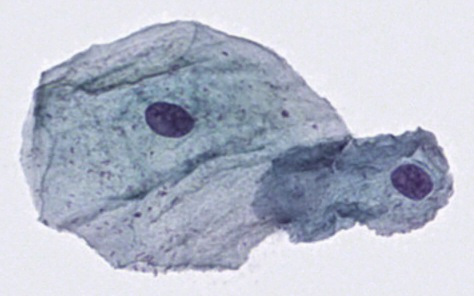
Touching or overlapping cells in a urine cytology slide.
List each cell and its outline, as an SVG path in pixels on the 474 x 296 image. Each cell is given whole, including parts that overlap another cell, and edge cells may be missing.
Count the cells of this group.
In this view: 2 superficial squamous cells.
- d="M45 72L33 94L31 112L23 124L20 154L37 214L45 225L55 230L77 234L99 256L119 270L148 274L184 270H237L245 264L251 250L269 234L287 230L306 216L351 140V134L342 117L332 105L313 92L307 82L276 52L247 38L225 34L191 20H175L149 26L117 42L97 44Z": superficial squamous cell
- d="M455 183L447 156L431 132L418 128L399 136L377 134L368 138L324 140L315 146L289 150L276 159L257 193L255 208L265 222L276 230L285 231L292 242L326 240L351 226H363L381 236L414 232L428 225L451 200Z": superficial squamous cell